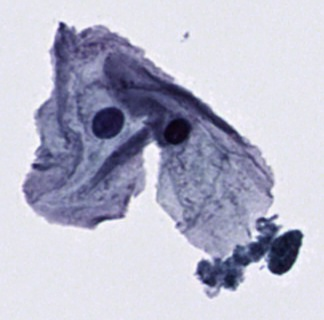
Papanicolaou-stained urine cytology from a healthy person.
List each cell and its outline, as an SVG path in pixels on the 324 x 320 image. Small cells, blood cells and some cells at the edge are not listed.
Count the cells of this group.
In this view: 2 superficial squamous cells.
- d="M59 22L57 36L51 48V72L55 89L35 112L39 148L35 152V161L25 176L23 195L33 211L48 226L95 230L98 223L128 210L130 200L141 196L144 187V153L163 131L165 110L174 86V78L164 75L151 65L139 47L99 24L77 33L68 29L64 22Z": superficial squamous epithelial cell
- d="M109 55L105 79L112 99L133 121L150 117L146 127L153 132L160 146L161 168L160 181L155 193L156 204L176 223L182 238L209 257L220 259L242 247L253 237L257 224L273 200L270 191L274 180L273 168L257 147L246 141L232 123L221 119L197 94L154 76L133 56L119 52Z": superficial squamous epithelial cell